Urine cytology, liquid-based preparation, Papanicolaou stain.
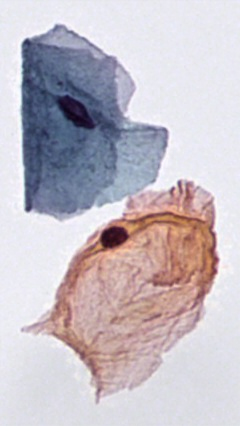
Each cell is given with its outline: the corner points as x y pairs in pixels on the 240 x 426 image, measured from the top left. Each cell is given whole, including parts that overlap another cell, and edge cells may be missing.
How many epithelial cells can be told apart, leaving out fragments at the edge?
In this view: 2 superficial squamous cells.
Superficial squamous epithelial cell at [56 25 42 35 28 37 22 45 22 160 26 183 24 207 30 213 42 213 67 221 95 205 116 203 152 185 158 177 165 155 168 130 160 125 137 123 127 118 126 111 136 86 120 62 92 45 88 39 76 35 64 25]
Superficial squamous epithelial cell at [186 179 170 189 149 189 128 197 124 214 102 226 74 253 56 290 53 306 40 319 22 327 26 333 51 336 66 343 87 366 92 377 92 388 101 399 122 389 133 389 153 376 162 364 164 354 184 335 194 330 203 319 204 299 220 271 218 237 214 230 216 208 212 194 208 190]